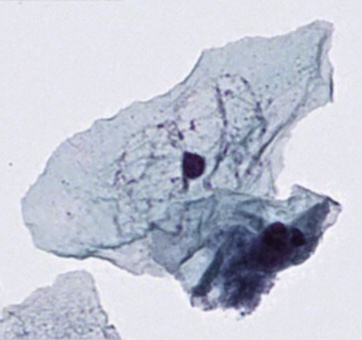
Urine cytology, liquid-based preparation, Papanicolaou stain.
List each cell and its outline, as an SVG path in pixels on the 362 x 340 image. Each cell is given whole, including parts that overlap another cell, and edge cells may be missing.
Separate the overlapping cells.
Cells identified: 2 superficial squamous cells.
- d="M333 25L321 20L281 36H252L221 48H209L199 56L197 66L187 79L165 95L131 104L117 116L96 121L89 129L65 140L51 154L45 170L23 197V220L35 245L45 252L71 260L101 258L137 276H181L196 256L211 246L221 229L238 223L241 216L257 202L269 201L277 196V180L285 164V145L292 129L303 116L329 103L333 98V66L329 58Z": superficial squamous epithelial cell
- d="M342 204L329 199L317 189L297 183L289 184L290 195L285 201L269 200L246 191L208 185L201 195L183 202L179 221L175 226L150 222L147 251L161 278L174 288L184 304L219 312L231 319L256 317L264 298L275 291L286 269L304 262L316 252L322 239L341 218Z": superficial squamous epithelial cell